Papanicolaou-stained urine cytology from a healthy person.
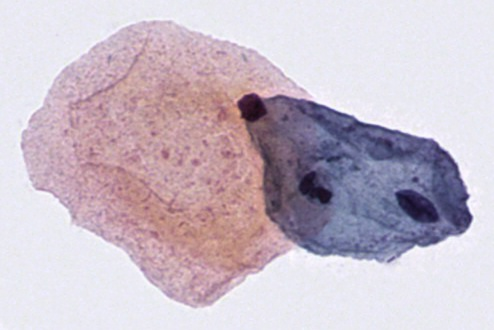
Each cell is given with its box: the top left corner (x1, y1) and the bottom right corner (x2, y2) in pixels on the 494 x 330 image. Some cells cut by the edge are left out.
- x1=21, y1=21, x2=321, y2=307: superficial squamous epithelial cell
- x1=249, y1=97, x2=473, y2=263: superficial squamous epithelial cell
2 superficial squamous cells.